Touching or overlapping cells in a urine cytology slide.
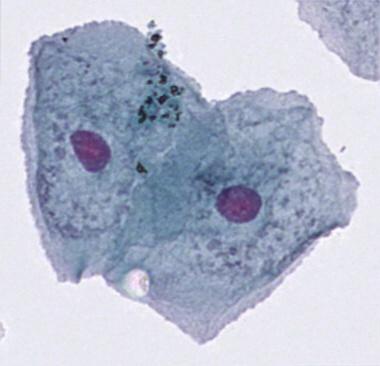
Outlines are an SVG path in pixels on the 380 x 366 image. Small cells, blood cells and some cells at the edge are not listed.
Superficial squamous epithelial cell at d="M119 21H98L36 39L28 51L30 85L24 99L20 135L26 155V191L40 242L57 278L63 283H80L82 279L96 273L107 275L117 270L126 251L130 248L150 249L172 241L184 229L194 203L216 179L228 147L224 120L214 104L204 101L198 81L166 59L159 41L148 39L130 25Z"
Superficial squamous epithelial cell at d="M296 91L281 93L262 87L234 93L220 103H203L182 121L173 147L157 170L134 189L130 199L128 214L118 233V243L102 273L121 295L150 307L190 335L196 343L212 341L228 323L237 320L244 312L267 298L285 276L312 252L321 238L349 224L358 202V181L352 173L343 170L324 145L321 117L311 101Z"
2 superficial squamous cells.